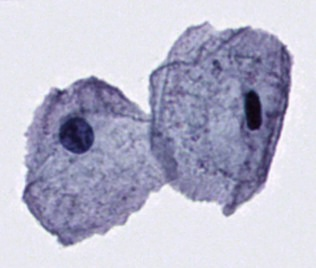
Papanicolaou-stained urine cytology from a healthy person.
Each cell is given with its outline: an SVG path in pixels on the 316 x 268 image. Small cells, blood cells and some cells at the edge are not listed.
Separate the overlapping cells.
Cells identified: 2 superficial squamous cells.
Superficial squamous cell at d="M203 22L185 30L174 42L166 60L150 74V143L153 156L170 186L194 202L218 203L228 216L238 206L253 199L268 180L272 158L284 126L294 58L292 52L280 40L262 29L242 26L218 32L211 23Z"
Superficial squamous cell at d="M94 76L76 80L67 88L50 89L35 111L34 119L26 131L24 165L27 176L22 200L40 226L55 235L56 240L64 246H72L88 236L106 234L110 228L124 223L130 214L141 208L150 194L171 182L178 166L176 148L167 133L136 102L115 86Z"